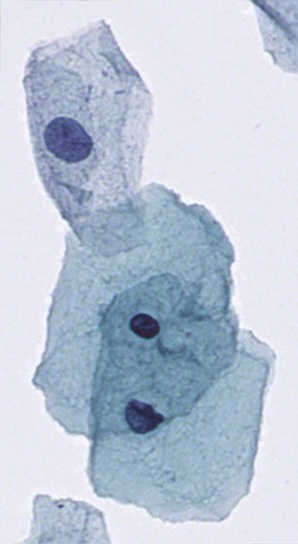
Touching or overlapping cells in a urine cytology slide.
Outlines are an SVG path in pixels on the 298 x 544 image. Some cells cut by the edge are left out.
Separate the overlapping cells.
3 superficial squamous cells.
- d="M96 22L72 36L35 46L25 67L23 85L27 98V123L39 178L52 201L71 225V234L89 251L102 258H110L140 247L145 239V212L140 182L153 102L144 82L119 50L109 27L103 22Z": superficial squamous cell
- d="M160 184H149L129 198L85 216L76 223L65 240L63 265L47 317L45 352L42 362L33 374V382L44 393L47 412L69 434H85L96 440L117 434L148 432L165 421L179 418L192 409L215 378L235 359L239 321L231 305V265L235 260L234 248L208 209L200 204L183 203L180 197Z": superficial squamous cell
- d="M155 277L122 293L105 314L103 341L89 404L87 434L91 438V447L87 460V476L99 498H110L115 502L143 507L151 516L165 522H221L228 517L252 484L261 435L263 402L273 378L275 354L249 330L240 328L231 307L211 306L176 278Z": superficial squamous cell